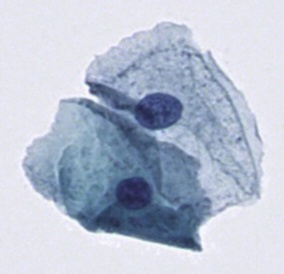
ThinPrep urine specimen, Pap stain; focal planes merged into one sharp picture.
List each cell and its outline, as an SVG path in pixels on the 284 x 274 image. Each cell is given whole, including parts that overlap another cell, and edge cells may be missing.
1. Superficial squamous cell: d="M160 23L149 31L138 32L94 60L86 69L84 79L100 109L99 140L105 146L116 174L124 183L127 199L160 203L188 222L200 225L227 207L252 205L258 200L262 177L260 163L264 146L256 119L244 95L221 72L211 55L197 46L190 29L177 23Z"
2. Superficial squamous cell: d="M58 105L52 131L30 143L22 161L25 175L34 189L56 203L63 214L77 220L88 231L118 233L198 253L202 247L198 229L218 209L201 189L194 159L176 146L158 140L117 109L85 97H68Z"
2 superficial squamous cells.